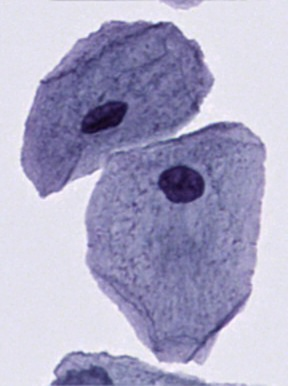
Touching or overlapping cells in a urine cytology slide.
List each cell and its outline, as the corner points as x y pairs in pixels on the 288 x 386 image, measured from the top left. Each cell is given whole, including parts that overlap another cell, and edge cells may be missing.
1. Superficial squamous epithelial cell: [202 47 186 38 179 28 168 21 109 21 97 32 76 42 69 54 39 83 32 109 26 119 20 163 26 177 33 182 41 196 48 197 63 188 68 181 98 171 120 153 129 153 150 143 164 141 186 127 195 118 214 81 204 61]
2. Superficial squamous epithelial cell: [242 123 222 121 168 141 157 141 136 149 116 151 105 163 86 209 87 267 99 288 130 321 142 345 163 363 204 365 218 333 236 317 252 293 252 275 258 259 256 244 260 235 260 209 266 189 266 147]
Cells identified: 2 superficial squamous cells.